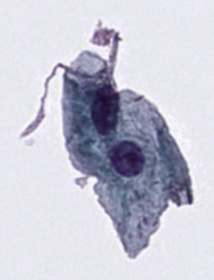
Papanicolaou-stained urine cytology from a healthy person.
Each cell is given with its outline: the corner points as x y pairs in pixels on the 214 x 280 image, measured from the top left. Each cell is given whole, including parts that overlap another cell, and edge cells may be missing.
- [84 51 67 68 64 75 62 130 70 163 82 177 97 179 108 175 124 161 130 133 128 135 127 106 113 67 103 54]: superficial squamous cell
- [123 90 117 94 114 123 117 136 98 175 95 193 125 246 127 259 133 260 144 252 150 237 159 226 167 203 186 206 194 202 191 167 169 125 150 100 133 90]: superficial squamous cell
In this view: 2 superficial squamous cells.